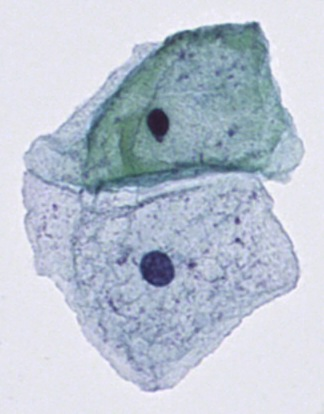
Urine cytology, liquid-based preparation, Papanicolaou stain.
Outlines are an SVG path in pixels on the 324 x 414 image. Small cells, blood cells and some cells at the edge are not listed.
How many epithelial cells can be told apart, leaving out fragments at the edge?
Cells identified: 2 superficial squamous cells.
1. Superficial squamous cell: d="M304 149L295 131L292 116L284 108L280 88L270 69V47L261 26L256 23H221L179 31L159 45H138L132 60L111 74L97 96L82 105L56 133L42 135L34 141L24 156L26 170L56 185H73L88 193H111L120 189H148L172 181L224 173H247L268 181L287 183L292 179V173L301 161Z"
2. Superficial squamous cell: d="M26 170L22 181V199L26 205L24 224L34 252L35 271L51 278L60 287L88 341L119 376L138 385L142 391L153 393L177 384L192 367L216 351L254 309L280 295H286L299 281L300 264L294 245L274 215L273 199L256 173L236 169H203L187 181H175L156 173L133 177L122 169L96 163L88 158L81 161L70 181H54L36 171Z"